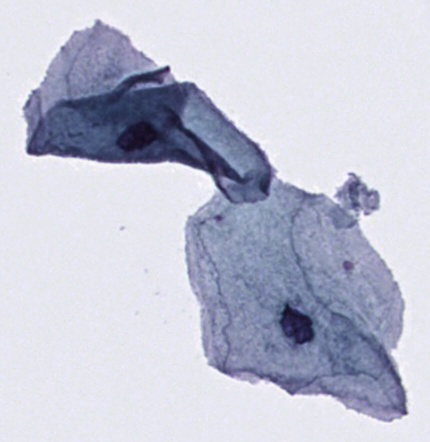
ThinPrep urine specimen, Pap stain; focal planes merged into one sharp picture.
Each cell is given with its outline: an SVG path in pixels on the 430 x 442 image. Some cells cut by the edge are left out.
- d="M28 96L20 131L33 158L96 160L114 164L194 165L212 177L222 193L236 201L247 202L264 193V197H269L272 193L277 172L276 161L255 142L231 109L193 83L173 82L130 38L105 21L95 20L79 30L68 46L52 60Z": superficial squamous epithelial cell
- d="M187 219L185 263L189 283L201 305V341L205 357L211 367L249 383L269 381L293 395H330L353 411L383 421H395L407 413V396L397 365L390 354L403 331L405 303L392 272L370 246L353 214L323 195L307 193L289 183L272 179L264 185H239L222 189Z": superficial squamous epithelial cell
Cells identified: 2 superficial squamous cells.